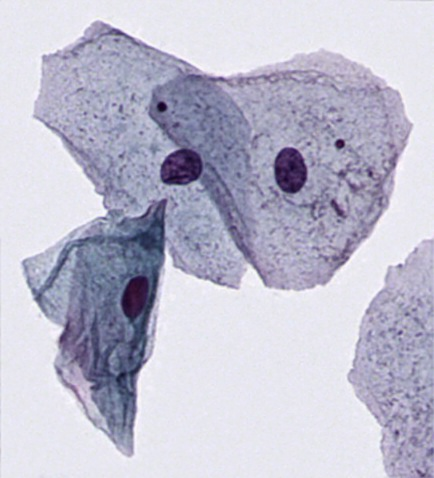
ThinPrep urine specimen, Pap stain; focal planes merged into one sharp picture.
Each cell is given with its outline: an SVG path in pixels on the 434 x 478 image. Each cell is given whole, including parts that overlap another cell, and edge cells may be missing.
Superficial squamous epithelial cell at d="M94 23L73 44L57 53L49 54L43 60V78L33 110L34 115L57 135L69 155L78 162L95 189L101 193L106 207L123 222L126 229L157 233L162 238L172 261L185 273L224 287L239 288L251 263L257 235L253 219L257 181L249 150L251 129L248 120L217 78L209 77L189 63L149 47L101 21Z"
Superficial squamous epithelial cell at d="M330 51L297 55L289 61L223 79L192 71L159 85L149 100L151 116L173 146L165 167L167 177L177 181L189 170L195 172L235 245L262 282L271 289L302 291L324 285L357 251L358 246L373 233L381 215L387 211L395 185L397 161L411 133V123L406 117L401 95L367 68Z"
Superficial squamous epithelial cell at d="M165 203L155 205L139 217L105 215L93 219L71 231L43 253L27 258L21 265L39 309L63 329L55 357L58 381L74 397L85 417L105 432L126 457L133 454L139 373L155 347L159 287L167 261Z"
In this view: 3 superficial squamous cells.